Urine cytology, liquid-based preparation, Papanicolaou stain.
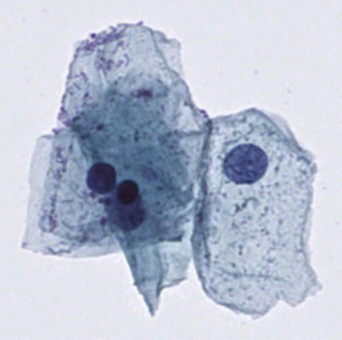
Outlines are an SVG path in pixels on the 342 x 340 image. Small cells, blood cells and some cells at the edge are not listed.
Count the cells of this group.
Cells identified: 3 superficial squamous cells.
1. Superficial squamous cell: d="M120 23L78 40L69 60L61 101V118L83 153L88 176L102 200L118 246L130 267L132 279L153 317L162 291L192 272L210 221L207 172L214 126L210 115L198 105L187 89L179 42L146 24Z"
2. Superficial squamous cell: d="M182 79L152 76L127 78L103 90L96 99L73 115L62 114L58 129L37 140L29 170L31 191L25 232L21 240L23 248L49 256L92 258L113 254L119 250L131 254L155 248L166 240L187 239L195 206L199 201V190L185 151V140L197 138L202 133L207 117L191 100Z"
3. Superficial squamous cell: d="M249 108L217 116L209 121L205 128L199 171L201 197L193 222L191 252L201 286L210 299L237 313L261 318L279 302L298 306L315 294L321 286L311 266L309 253L313 182L317 165L312 153L298 144L287 122L275 114Z"